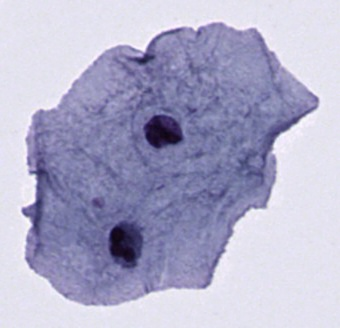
ThinPrep urine specimen, Pap stain; focal planes merged into one sharp picture.
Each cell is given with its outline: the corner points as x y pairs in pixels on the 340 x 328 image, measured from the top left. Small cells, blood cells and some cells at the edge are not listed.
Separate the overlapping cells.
Cells identified: 2 superficial squamous cells.
1. Superficial squamous epithelial cell: [323 99 302 85 255 26 241 31 223 24 205 24 200 28 167 28 157 35 146 51 133 44 124 44 104 52 79 88 67 100 39 114 31 124 29 164 49 192 70 212 102 227 127 225 159 207 202 194 219 183 242 181 253 176 263 178 269 151 275 139 306 120]
2. Superficial squamous epithelial cell: [34 111 29 165 37 197 34 205 22 208 30 223 25 257 30 271 46 288 90 308 132 303 175 289 205 291 212 283 226 253 225 242 231 229 268 202 279 168 274 145 264 139 257 139 222 157 191 159 166 150 131 121 107 108 90 105 45 105]